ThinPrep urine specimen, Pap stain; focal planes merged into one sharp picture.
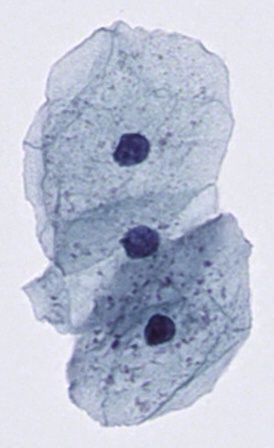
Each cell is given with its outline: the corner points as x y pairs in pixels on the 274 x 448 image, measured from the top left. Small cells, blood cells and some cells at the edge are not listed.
- [197 42 176 35 127 29 114 22 62 56 48 79 50 101 29 118 24 133 23 186 25 195 35 207 44 253 63 274 94 268 116 250 140 243 147 234 169 223 191 197 205 191 217 181 235 121 230 106 227 67 211 57]: superficial squamous epithelial cell
- [216 185 209 184 193 190 170 189 126 194 97 204 75 217 55 238 49 252 50 267 39 278 23 286 23 292 29 296 35 316 60 332 77 334 81 338 126 338 143 328 157 313 179 307 197 290 224 237 239 231 234 217 222 212]: superficial squamous epithelial cell
- [233 216 224 212 171 240 147 257 125 263 95 294 77 330 77 342 67 366 69 400 85 410 97 423 106 428 133 426 163 416 167 412 189 408 212 389 251 335 251 244]: superficial squamous epithelial cell
3 superficial squamous cells.